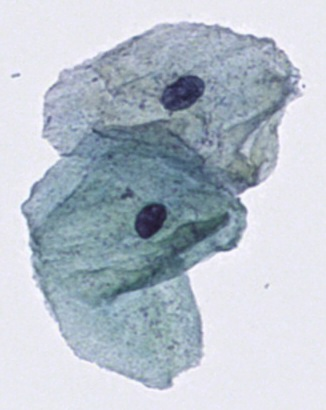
Papanicolaou-stained urine cytology from a healthy person.
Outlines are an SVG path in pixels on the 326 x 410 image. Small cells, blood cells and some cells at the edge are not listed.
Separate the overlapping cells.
3 superficial squamous cells.
- d="M301 74L277 43L269 37L244 35L220 25H203L189 21L163 23L119 43L103 54L63 70L54 86L45 93L43 137L63 157L111 163L132 159H159L169 163L203 189L239 195L260 184L275 171L279 159L278 125L287 105L303 93Z": superficial squamous cell
- d="M161 121H132L96 131L75 141L86 166L85 177L63 199L30 223L33 236L29 259L37 273L69 296L82 301L92 311L118 296L157 285L207 258L233 251L244 234V201L219 183L213 176L211 164Z": superficial squamous cell
- d="M65 149L31 184L20 204V212L28 226L35 276L44 306L74 357L92 368L141 389L168 392L175 376L197 368L203 362L206 349L204 313L187 267L159 205L145 188L113 172L85 151Z": superficial squamous cell